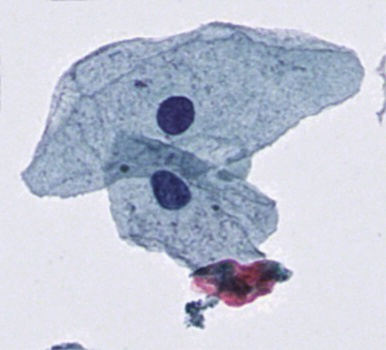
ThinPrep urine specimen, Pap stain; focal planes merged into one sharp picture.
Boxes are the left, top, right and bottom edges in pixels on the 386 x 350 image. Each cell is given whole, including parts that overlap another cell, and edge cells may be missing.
Superficial squamous cells: left=23, top=21, right=365, bottom=197; left=107, top=133, right=279, bottom=269; left=190, top=258, right=294, bottom=310
In this view: 3 superficial squamous cells.